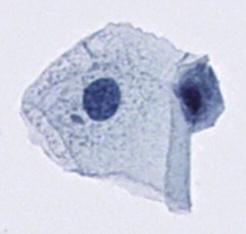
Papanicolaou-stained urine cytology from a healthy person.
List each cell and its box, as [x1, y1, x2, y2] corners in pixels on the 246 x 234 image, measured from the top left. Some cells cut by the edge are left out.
Superficial squamous cells: [174, 54, 225, 132]; [20, 23, 212, 214]
In this view: 2 superficial squamous cells.